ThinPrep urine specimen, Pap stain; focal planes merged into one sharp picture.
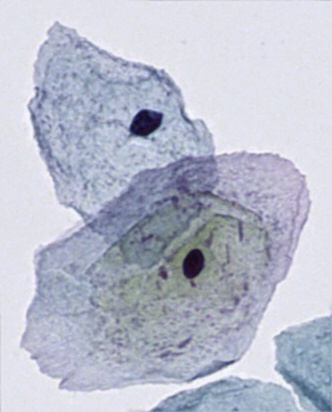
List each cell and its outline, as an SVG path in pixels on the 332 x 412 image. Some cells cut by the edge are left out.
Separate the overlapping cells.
In this view: 2 superficial squamous cells.
1. Superficial squamous cell: d="M58 22L50 28L48 38L39 50L34 66L36 92L28 102L40 156L54 181L56 196L61 204L76 210L91 227L112 240L126 260L136 264H153L184 236L202 209L204 200L216 188L218 168L214 142L202 120L188 118L185 115L182 94L167 73L148 64L131 62L106 53L82 38L76 30Z"
2. Superficial squamous cell: d="M301 171L291 161L277 154L233 152L218 156H192L164 170L140 173L94 219L34 252L36 291L26 314L22 348L32 355L43 373L57 381L62 389L72 392H95L136 384L164 382L188 384L230 367L244 356L254 341L260 320L274 296L276 286L289 272L300 230L310 212V195Z"